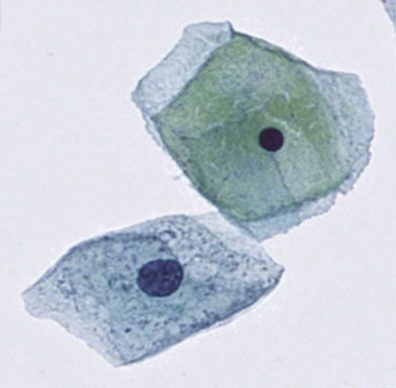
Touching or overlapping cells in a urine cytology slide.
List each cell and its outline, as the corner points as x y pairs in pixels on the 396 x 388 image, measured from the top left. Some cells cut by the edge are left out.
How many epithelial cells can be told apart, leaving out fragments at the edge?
2 superficial squamous cells.
1. Superficial squamous epithelial cell: [186 26 168 57 136 87 133 103 141 120 163 145 191 188 225 215 254 246 263 246 268 239 277 238 298 224 323 215 335 200 363 177 371 163 375 134 373 107 356 76 305 65 265 42 235 31 228 21]
2. Superficial squamous epithelial cell: [284 270 242 228 228 223 221 215 213 212 201 216 172 214 80 242 28 288 24 294 24 304 33 316 50 319 62 325 90 348 100 352 110 363 116 366 129 366 166 351 201 331 226 325 242 310 274 290]